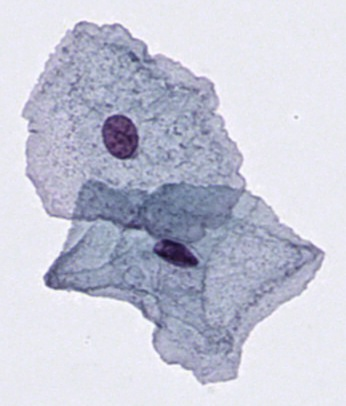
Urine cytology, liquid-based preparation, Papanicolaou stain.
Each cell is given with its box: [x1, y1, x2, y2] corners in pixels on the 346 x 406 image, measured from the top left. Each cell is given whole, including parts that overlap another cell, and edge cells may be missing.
1. Superficial squamous cell: [23, 21, 245, 245]
2. Superficial squamous cell: [43, 181, 325, 383]
In this view: 2 superficial squamous cells.